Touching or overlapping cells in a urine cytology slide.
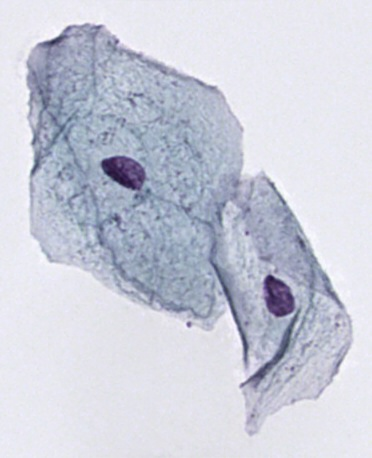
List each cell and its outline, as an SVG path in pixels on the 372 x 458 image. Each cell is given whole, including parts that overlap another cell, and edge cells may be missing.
1. Superficial squamous epithelial cell: d="M71 25L56 38L35 46L28 55V119L32 128L34 163L28 184L30 231L40 243L48 261L86 269L103 285L142 307L174 315L195 329H212L228 309V294L222 275L226 255L222 213L227 202L236 193L244 171L242 125L233 115L222 91L214 85H208L196 77L180 73L151 57L128 49L103 25Z"
2. Superficial squamous epithelial cell: d="M269 169L255 178L249 175L240 178L232 175L222 176L218 187L209 189V203L205 207L208 217L206 232L211 242V262L226 291L243 343L245 382L240 385L246 404L248 435L260 432L275 412L292 401L318 396L339 368L350 346L353 332L348 305L335 291L329 274L318 261L314 245L272 181Z"
2 superficial squamous cells.